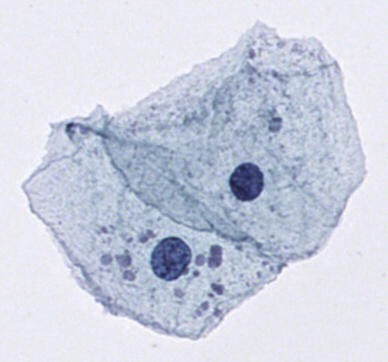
Papanicolaou-stained urine cytology from a healthy person.
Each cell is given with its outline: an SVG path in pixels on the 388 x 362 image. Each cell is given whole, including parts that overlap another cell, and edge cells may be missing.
1. Superficial squamous cell: d="M94 123L107 159L125 186L142 202L179 223L212 231L230 246L268 255L283 264L304 261L321 252L340 223L346 202L364 181L366 163L356 122L348 107L342 71L335 60L326 53L318 40L312 37L283 39L265 23H258L246 31L230 50L216 59L196 65L190 73L174 79L136 106Z"
2. Superficial squamous cell: d="M55 124L48 139L46 157L25 181L24 191L32 213L48 228L67 259L77 284L101 302L108 312L129 317L156 333L185 339H203L230 311L278 277L288 261L282 254L245 232L226 205L184 181L178 157L167 147L122 137L111 127L107 113L102 109L96 110L86 119L76 117Z"
Cells identified: 2 superficial squamous cells.